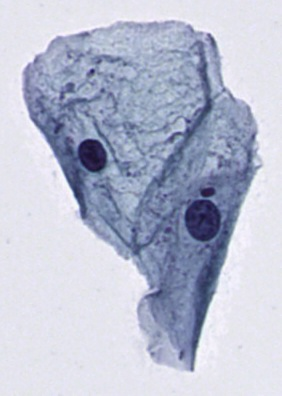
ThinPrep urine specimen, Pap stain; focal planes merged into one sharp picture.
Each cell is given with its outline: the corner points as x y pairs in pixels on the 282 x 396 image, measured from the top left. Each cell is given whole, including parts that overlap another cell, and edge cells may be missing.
1. Superficial squamous epithelial cell: [177 20 124 20 104 28 60 36 23 72 23 96 27 111 64 170 77 196 82 220 92 233 112 245 120 255 133 260 164 227 183 212 194 196 211 155 213 110 217 100 227 91 223 85 221 56 214 39 207 33 199 32 187 23]
2. Superficial squamous epithelial cell: [225 90 212 99 185 130 141 196 131 219 131 258 151 286 150 292 141 298 137 308 147 350 157 364 184 372 191 372 195 366 195 355 205 314 215 296 241 206 254 175 263 164 257 144 257 122 251 108]
2 superficial squamous cells.